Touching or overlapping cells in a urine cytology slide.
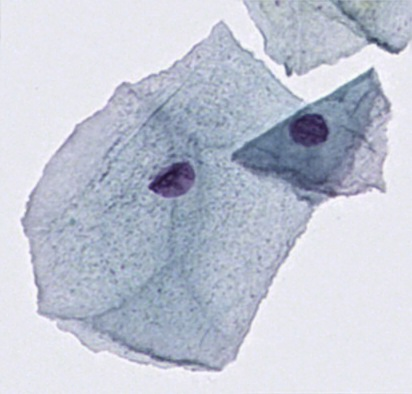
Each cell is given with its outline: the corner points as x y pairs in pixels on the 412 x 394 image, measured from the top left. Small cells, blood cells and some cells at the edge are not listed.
Superficial squamous epithelial cell at [378 73 364 72 324 99 303 105 288 119 241 146 234 155 234 161 260 179 273 179 290 185 295 192 316 204 335 197 352 197 384 190 386 183 382 175 382 165 388 152 388 125 392 116 392 105 382 90]
Superficial squamous epithelial cell at [227 23 215 26 204 41 170 68 137 83 124 83 117 88 108 105 82 121 52 155 30 193 22 227 30 241 32 267 38 289 38 311 56 323 60 330 76 336 92 351 108 351 134 363 164 369 224 369 239 353 240 345 276 272 298 237 306 231 314 209 336 194 344 166 328 145 328 134 323 121 298 95 284 87 264 62 254 53 246 51 235 40]
Cells identified: 2 superficial squamous cells.